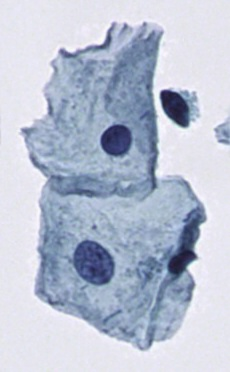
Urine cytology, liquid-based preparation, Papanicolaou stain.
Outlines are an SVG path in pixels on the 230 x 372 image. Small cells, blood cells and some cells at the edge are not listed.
Superficial squamous cell at d="M116 22L110 27L109 35L103 44L81 48L77 52L62 50L53 60V76L44 90L47 114L23 130V140L33 166L44 173L51 183L63 190L91 198L117 195L131 200H143L157 184L155 169L159 152V133L153 100V74L163 29L151 22H145L136 28Z"
Superficial squamous cell at d="M51 177L39 198L41 219L37 237L39 269L35 282L36 296L58 312L80 317L111 338L125 340L140 350H147L151 344L175 336L181 328L193 295V279L188 274L187 267L195 259V242L207 216L189 182L181 176H142L129 180L95 174H61Z"
In this view: 2 superficial squamous cells.